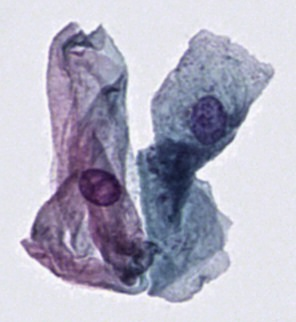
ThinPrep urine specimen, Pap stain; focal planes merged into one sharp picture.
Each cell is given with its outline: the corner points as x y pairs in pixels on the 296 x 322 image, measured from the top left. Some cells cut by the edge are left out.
- [212 31 200 31 192 37 187 51 177 66 167 74 161 88 150 101 155 147 176 167 189 175 194 175 230 144 250 105 274 74 272 65 256 61 244 48]: superficial squamous cell
- [71 23 54 35 48 49 46 98 54 143 50 177 57 193 76 191 82 199 86 209 86 233 94 250 99 251 114 268 146 275 156 259 156 249 146 239 140 215 124 187 124 175 132 155 130 125 126 111 126 63 105 28 101 27 85 35 78 23]: superficial squamous cell
- [82 122 72 133 64 179 37 216 22 247 49 273 59 278 126 296 143 294 149 284 147 235 139 210 119 179 115 157 107 139 96 126]: superficial squamous cell
- [156 141 136 155 138 200 154 252 150 264 150 295 182 302 194 296 227 267 226 241 232 223 214 202 212 187 195 178 198 166 195 149 180 143]: superficial squamous cell
4 superficial squamous cells.